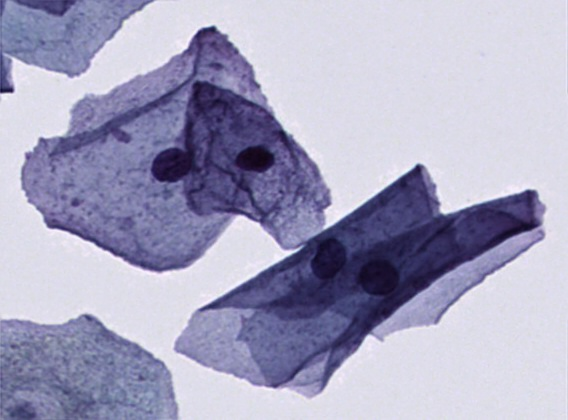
Urine cytology, liquid-based preparation, Papanicolaou stain.
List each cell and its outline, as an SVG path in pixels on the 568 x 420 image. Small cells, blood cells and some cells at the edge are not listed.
1. Superficial squamous cell: d="M203 30L196 35L192 43L196 56V77L190 85L182 143L190 160V170L186 176L188 205L198 214H241L252 218L282 248L296 250L323 229L324 211L330 204V192L313 161L285 132L270 106L263 99L247 98L222 83L221 71L244 59L216 28Z"
2. Superficial squamous cell: d="M218 28H202L192 38L186 52L178 54L156 72L142 74L102 96H82L72 107L67 134L39 139L22 165V189L27 200L41 213L48 227L73 233L134 267L150 272L182 270L199 259L226 230L234 216L244 213L250 207L252 189L248 179L249 163L257 156L263 140L277 129L278 123L258 88L252 68Z"
3. Superficial squamous cell: d="M472 257L457 249L453 222L449 216L441 214L432 178L424 166H418L388 186L384 192L374 196L363 207L328 230L316 234L296 254L282 259L208 306L197 309L186 330L177 338L174 349L178 354L187 356L202 366L234 374L257 386L291 388L304 397L313 398L324 390L340 364L357 350L368 333L377 332L395 312L440 278L441 273L430 260L435 249L445 250L458 264L470 268Z"
4. Superficial squamous cell: d="M541 194L535 192L501 198L389 241L349 262L299 281L279 296L264 301L245 317L239 325L241 339L270 385L296 394L326 385L338 375L369 338L381 337L389 340L414 327L437 326L441 316L459 297L541 242L549 232Z"
4 superficial squamous cells.